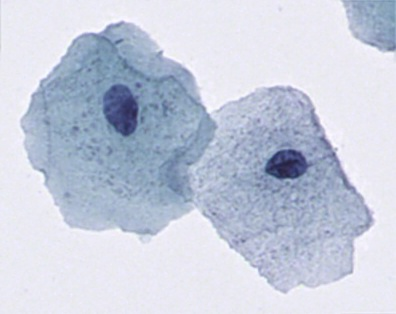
Touching or overlapping cells in a urine cytology slide.
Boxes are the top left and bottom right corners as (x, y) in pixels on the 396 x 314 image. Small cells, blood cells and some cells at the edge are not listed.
Superficial squamous cells: (20, 21), (216, 237); (164, 85), (374, 293)
2 superficial squamous cells.